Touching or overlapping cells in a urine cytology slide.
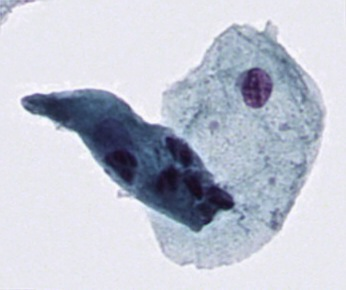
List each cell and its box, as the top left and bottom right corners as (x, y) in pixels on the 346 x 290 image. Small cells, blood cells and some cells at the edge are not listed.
- (20, 86), (152, 195): superficial squamous cell
- (161, 23), (327, 269): superficial squamous cell
- (134, 122), (236, 236): superficial squamous cell
In this view: 3 superficial squamous cells.